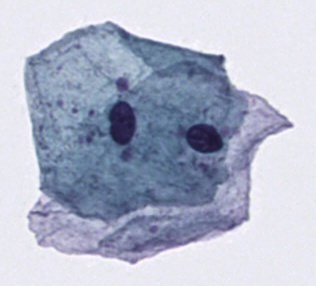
Papanicolaou-stained urine cytology from a healthy person.
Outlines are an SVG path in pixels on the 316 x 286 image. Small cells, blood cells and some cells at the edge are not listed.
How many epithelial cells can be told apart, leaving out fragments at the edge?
Cells identified: 2 superficial squamous cells.
Superficial squamous epithelial cell at d="M27 58L24 63V85L32 120V137L40 164V189L46 197L70 213L92 221H120L132 213L151 207H204L214 200L226 177L228 145L240 128L246 105L243 91L235 88L224 71L223 57L195 53L190 49L136 37L116 23L106 21L71 31L38 54Z"
Superficial squamous epithelial cell at d="M295 125L280 115L262 96L237 90L225 76L214 73L197 62H178L147 76L120 96L112 107L77 129L61 151L51 182L31 214V229L35 231L43 249L56 248L73 255L102 257L138 266L148 257L214 239L249 221L252 213L251 189L257 152L267 139Z"